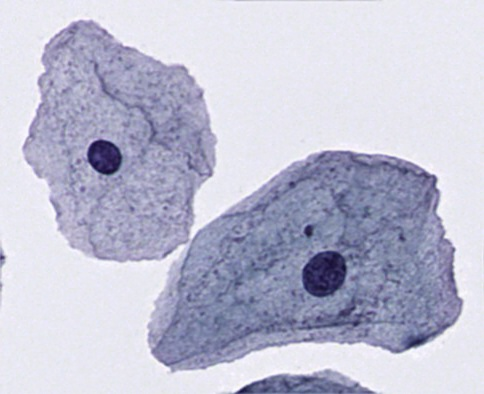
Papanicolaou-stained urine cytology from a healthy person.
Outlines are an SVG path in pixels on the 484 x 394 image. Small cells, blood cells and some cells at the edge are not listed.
1. Superficial squamous epithelial cell: d="M76 21L59 32L43 51L44 71L38 79V89L42 97L22 148L24 159L39 178L47 181L50 187V202L56 212V223L61 234L74 249L95 259L108 261L160 259L170 255L187 241L194 225L192 201L201 185L214 173L216 138L210 127L204 95L200 85L185 67L164 65L152 57H146L115 40L108 31L93 21Z"
2. Superficial squamous epithelial cell: d="M435 176L408 161L386 155L350 151H322L292 164L264 187L202 227L183 256L172 264L148 323L150 352L169 369L193 371L234 361L252 351L290 343H368L391 353H402L428 343L455 324L463 307L452 269L454 247L447 239L444 223L436 212L440 194Z"
2 superficial squamous cells.